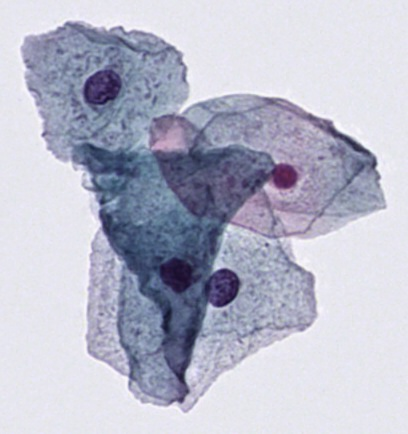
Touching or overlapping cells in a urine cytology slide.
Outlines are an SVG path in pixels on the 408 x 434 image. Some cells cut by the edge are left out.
- d="M26 38L22 45L26 87L36 101L41 115L42 137L47 148L83 175L102 180L128 181L137 166L153 155L156 147L168 135L172 123L190 97L182 53L158 36L145 31H128L123 27L100 29L83 21L64 23L53 31Z": superficial squamous cell
- d="M152 136L153 158L167 185L188 211L201 217L240 225L269 237L313 239L332 233L364 215L386 207L376 156L365 146L340 132L332 121L311 115L281 97L226 95L194 103L182 115L160 119Z": superficial squamous cell
- d="M76 143L69 148L68 157L80 170L94 206L86 280L85 345L89 359L124 378L149 404L172 411H182L191 402L187 389L189 360L211 299L216 272L223 258L230 228L251 193L268 178L275 159L271 154L259 150L214 146L173 150L124 143H102L95 140Z": superficial squamous cell
- d="M243 149L171 151L160 156L166 179L182 208L204 221L199 228L189 230L173 215H164L143 223L111 221L104 226L103 236L128 274L127 284L116 293L114 329L116 340L124 351L128 364V388L142 403L162 407L177 405L184 411H192L219 376L266 345L306 330L318 317L314 275L296 263L292 246L280 235L274 215L265 200L264 181L258 168V157Z": superficial squamous cell
In this view: 4 superficial squamous cells.